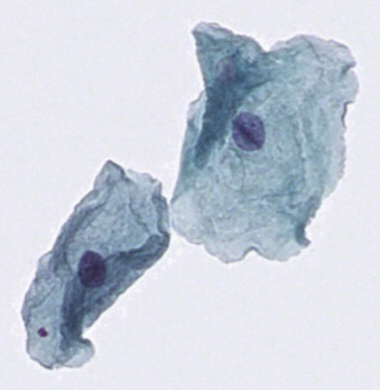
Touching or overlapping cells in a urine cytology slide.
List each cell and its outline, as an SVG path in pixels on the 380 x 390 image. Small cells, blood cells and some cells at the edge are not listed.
1. Superficial squamous cell: d="M344 44L313 35H298L278 42L268 53H256L253 51L250 40L241 38L236 41L225 64L207 80L205 90L188 109V128L182 143L180 173L170 201V223L179 235L204 246L207 252L224 263H236L250 253H260L272 261H284L310 245L306 227L344 174L346 110L358 94V77L354 73L356 62L354 55Z"
2. Superficial squamous cell: d="M153 176L126 171L116 161L104 163L92 190L80 199L59 231L58 239L51 250L38 259L36 277L22 303V319L26 328V351L44 368L82 367L88 363L96 349L94 343L85 337L86 329L148 267L157 262L170 243L168 204L160 183Z"
In this view: 2 superficial squamous cells.